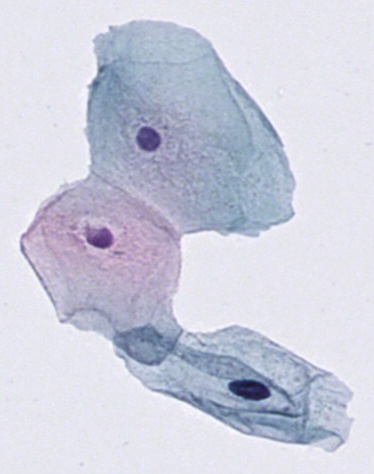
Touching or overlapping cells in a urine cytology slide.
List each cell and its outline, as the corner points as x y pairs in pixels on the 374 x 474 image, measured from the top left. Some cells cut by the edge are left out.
- [95 38 93 47 99 69 87 89 85 134 89 143 91 173 96 179 117 191 143 215 178 235 217 231 226 235 257 237 265 229 281 225 293 217 295 180 283 143 258 104 229 74 208 40 188 27 147 19 112 27]: superficial squamous epithelial cell
- [45 199 21 239 21 251 54 304 61 322 69 323 77 329 97 331 117 345 139 331 148 331 157 336 176 324 173 317 173 299 181 275 181 237 161 213 121 187 96 175 64 185]: superficial squamous epithelial cell
- [122 352 128 369 146 388 191 404 241 433 280 443 335 451 342 446 351 432 351 389 331 372 321 370 247 327 231 325 203 333 189 333 178 329 153 346 138 351]: superficial squamous epithelial cell
3 superficial squamous cells.